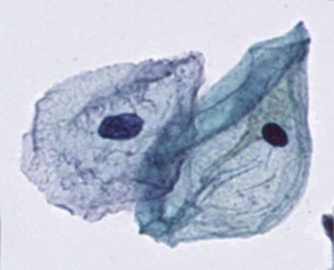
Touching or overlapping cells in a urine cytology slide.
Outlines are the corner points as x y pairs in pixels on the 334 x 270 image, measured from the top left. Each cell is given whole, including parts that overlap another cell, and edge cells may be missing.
Superficial squamous cell at [205 58 199 51 193 51 179 57 145 59 140 63 117 63 79 73 59 82 33 107 33 123 21 140 19 165 23 175 40 189 51 204 91 223 105 215 127 211 135 205 161 204 177 185 185 161 201 139 197 123 197 91 205 75]
Superficial squamous cell at [303 24 299 23 280 37 253 46 244 54 233 72 195 100 181 105 165 123 141 159 135 177 135 221 140 232 168 247 207 239 244 239 271 231 297 206 307 189 313 152 307 120 307 57 311 41]
Cells identified: 2 superficial squamous cells.